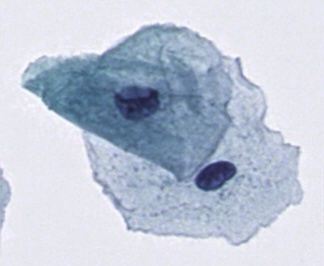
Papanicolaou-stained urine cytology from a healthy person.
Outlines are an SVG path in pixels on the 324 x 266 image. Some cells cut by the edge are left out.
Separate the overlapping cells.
2 superficial squamous cells.
- d="M22 73V85L40 97L59 116L88 133L115 143L128 153L152 161L182 179H190L216 155L218 145L230 124L228 99L236 79V68L214 45L190 29L170 23L146 25L102 55L86 53L73 57H41L27 66Z": superficial squamous cell
- d="M235 57L222 60L215 70L200 78L194 87L183 91H168L140 113L112 121L100 133L85 135L84 144L92 177L121 213L126 227L133 232L176 235L192 239L220 237L234 245H242L272 223L286 208L302 200L304 195L298 180L300 150L265 123L264 93L259 86L244 77L241 63Z": superficial squamous cell